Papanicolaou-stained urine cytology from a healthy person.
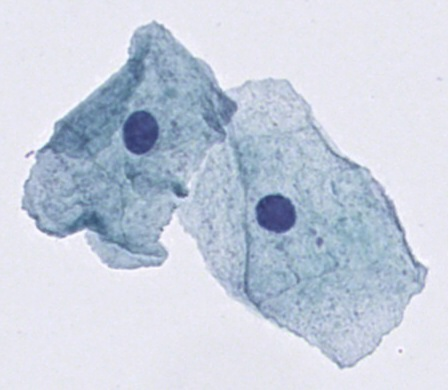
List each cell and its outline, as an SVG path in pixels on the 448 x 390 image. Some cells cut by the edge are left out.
Superficial squamous cell at d="M162 24L148 23L136 29L128 46L126 65L78 107L62 117L55 125L48 143L37 153L32 171L24 183L22 207L34 219L36 226L51 237H68L76 231H87L120 243L133 251L152 249L157 245L165 226L170 223L176 202L188 195L190 181L203 163L206 153L225 140L226 127L234 115L235 105L217 85L210 67L186 51Z"
Superficial squamous cell at d="M247 81L229 93L220 94L208 107L206 116L214 131V138L196 169L190 188L182 195L178 205V219L184 230L196 239L206 266L230 297L316 346L338 366L351 367L371 354L383 336L400 324L404 309L411 298L423 290L428 273L413 257L396 209L381 185L366 168L346 159L318 127L307 103L286 79Z"
2 superficial squamous cells.